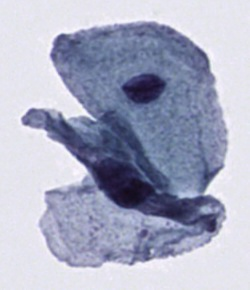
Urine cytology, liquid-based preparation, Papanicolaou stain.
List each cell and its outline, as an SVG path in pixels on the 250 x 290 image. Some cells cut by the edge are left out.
1. Superficial squamous cell: d="M58 36L53 43L51 61L71 94L97 119L115 153L137 165L142 174L163 192L180 197H197L206 192L213 177L221 171L227 152V129L207 55L194 42L172 27L152 21L102 25Z"
2. Superficial squamous cell: d="M22 117L28 129L53 139L66 153L77 159L115 201L127 206H140L168 195L171 184L129 114L119 110H108L101 114L72 116L46 107H35Z"
3. Superficial squamous cell: d="M39 219L40 230L52 254L72 267H99L108 261L135 265L169 259L199 249L218 236L225 225L226 212L217 197L203 195L194 199H182L156 182L130 159L108 157L94 164L90 169V178L48 191L45 194L47 209Z"
3 superficial squamous cells.